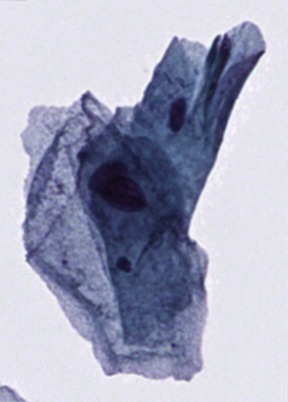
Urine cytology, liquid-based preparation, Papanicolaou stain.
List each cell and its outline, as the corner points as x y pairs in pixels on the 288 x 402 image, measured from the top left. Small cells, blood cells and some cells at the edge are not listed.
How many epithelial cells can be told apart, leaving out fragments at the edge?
In this view: 2 superficial squamous cells.
- [252 22 246 21 232 31 223 33 208 47 197 41 173 40 156 65 152 81 144 92 141 103 132 110 128 126 93 142 82 156 82 195 85 207 100 235 111 245 120 245 129 237 135 227 138 213 141 211 152 217 157 231 187 229 216 159 234 101 266 49 266 42 260 30]: superficial squamous epithelial cell
- [37 106 30 111 28 125 22 133 24 147 32 157 31 168 24 183 26 215 22 226 22 239 27 263 56 295 60 307 75 330 90 341 105 373 136 373 149 379 173 377 190 381 203 365 202 334 208 316 208 257 188 235 192 207 182 193 173 163 159 144 132 127 128 112 118 111 111 115 90 93 84 94 79 102 68 107]: superficial squamous epithelial cell